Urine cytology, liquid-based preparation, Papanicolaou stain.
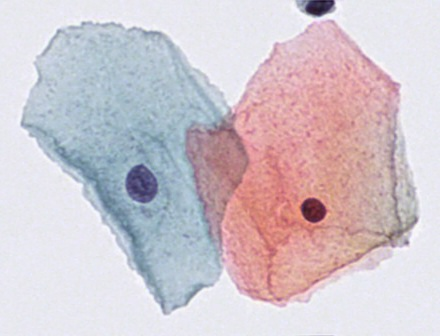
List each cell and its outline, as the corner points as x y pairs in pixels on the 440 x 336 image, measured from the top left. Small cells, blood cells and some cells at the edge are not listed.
- [62 28 36 60 38 80 22 114 22 126 38 142 48 158 83 185 85 196 114 232 131 266 144 278 149 292 161 310 170 314 186 305 202 289 216 284 220 278 222 226 230 200 248 168 246 144 236 130 232 113 222 92 203 73 191 67 179 47 166 34 156 30 125 28 113 22 86 22]: superficial squamous epithelial cell
- [333 20 313 22 294 39 276 44 247 82 235 107 211 124 193 125 184 138 184 150 192 169 194 189 198 194 206 226 220 246 220 258 224 269 240 293 252 300 284 307 309 300 318 288 342 276 378 267 394 248 408 243 408 236 420 216 416 187 408 166 406 146 398 121 400 87 365 56]: superficial squamous epithelial cell
Cells identified: 2 superficial squamous cells.